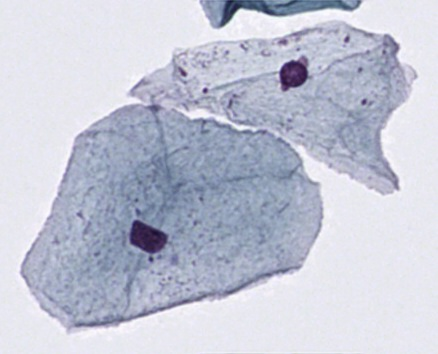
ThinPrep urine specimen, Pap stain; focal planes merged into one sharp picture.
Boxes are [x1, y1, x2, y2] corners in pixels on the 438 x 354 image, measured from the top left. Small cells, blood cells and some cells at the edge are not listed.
Superficial squamous epithelial cell at [129, 21, 417, 195]
Superficial squamous epithelial cell at [21, 103, 323, 331]
In this view: 2 superficial squamous cells.